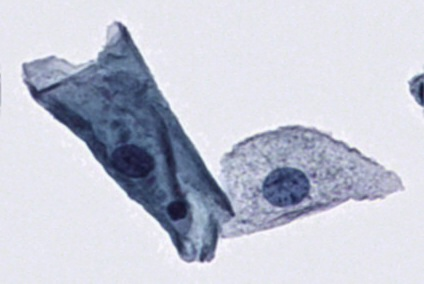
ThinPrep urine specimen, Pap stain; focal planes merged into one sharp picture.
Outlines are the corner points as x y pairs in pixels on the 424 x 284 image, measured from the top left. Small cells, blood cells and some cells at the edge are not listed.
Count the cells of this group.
Cells identified: 2 superficial squamous cells.
- [25 63 22 66 22 78 32 98 85 141 125 193 143 205 165 227 182 259 188 262 210 262 216 252 220 226 230 216 230 201 181 128 178 118 170 110 127 28 120 22 112 22 108 27 102 52 88 65 78 68 59 58 43 58]: superficial squamous cell
- [402 180 342 140 336 140 321 130 291 124 248 136 225 154 218 166 220 185 216 188 212 201 212 222 218 237 239 238 290 224 350 200 378 200 402 190]: superficial squamous cell